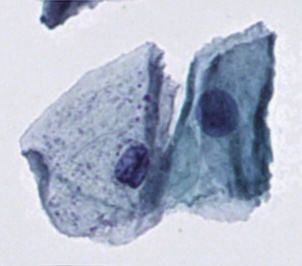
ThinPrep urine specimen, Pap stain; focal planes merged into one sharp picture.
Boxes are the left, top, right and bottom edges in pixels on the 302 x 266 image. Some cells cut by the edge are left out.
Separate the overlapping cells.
2 superficial squamous cells.
Superficial squamous cell at left=161, top=23, right=275, bottom=223
Superficial squamous cell at left=19, top=44, right=203, bottom=246